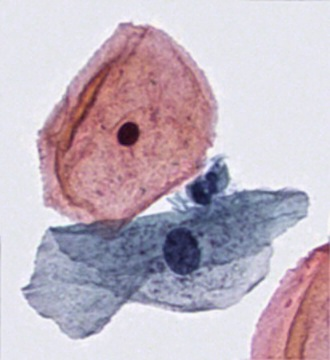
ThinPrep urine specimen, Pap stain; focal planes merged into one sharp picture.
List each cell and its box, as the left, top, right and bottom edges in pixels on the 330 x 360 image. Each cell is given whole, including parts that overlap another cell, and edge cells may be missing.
Superficial squamous cells: left=36, top=22, right=219, bottom=240; left=23, top=188, right=309, bottom=338
Cells identified: 2 superficial squamous cells.